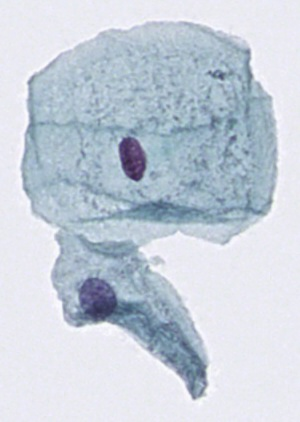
Urine cytology, liquid-based preparation, Papanicolaou stain.
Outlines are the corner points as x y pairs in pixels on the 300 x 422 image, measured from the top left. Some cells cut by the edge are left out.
Superficial squamous epithelial cell at [31 73 30 118 23 137 23 188 29 197 32 211 48 226 73 234 92 251 119 255 149 240 161 239 174 233 184 233 191 239 213 244 227 244 265 218 274 201 279 174 278 120 270 95 255 81 250 67 247 41 244 43 220 30 186 23 145 22 120 31 101 30]
Superficial squamous epithelial cell at [54 231 53 240 60 245 61 252 52 270 51 279 54 295 62 304 66 323 73 328 97 323 116 325 139 342 156 362 180 377 193 399 202 399 210 363 208 350 183 299 166 276 149 271 132 239 91 242 64 227]
Cells identified: 2 superficial squamous cells.